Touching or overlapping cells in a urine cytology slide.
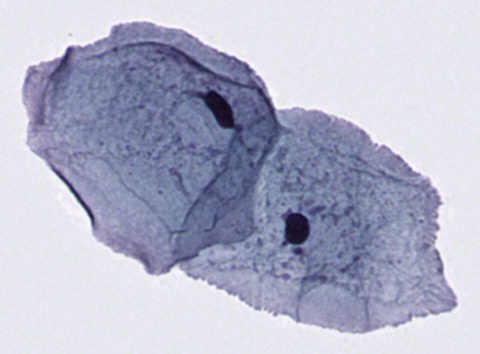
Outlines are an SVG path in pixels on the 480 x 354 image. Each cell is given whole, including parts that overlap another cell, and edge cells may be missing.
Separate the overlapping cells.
2 superficial squamous cells.
Superficial squamous cell at d="M122 23L105 39L83 47H71L61 58L37 63L27 69L22 87V102L30 119L26 141L33 152L48 163L74 193L90 216L92 231L98 240L122 255L138 259L150 274L164 275L197 256L206 247L238 243L254 229L256 190L262 167L280 136V121L267 86L244 62L206 46L186 31L166 29L154 23Z"
Superficial squamous cell at d="M174 238L177 263L180 269L193 279L210 283L258 311L290 316L304 325H315L343 333H369L382 327H398L417 317L452 311L458 303V297L446 282L442 257L436 249L438 209L442 199L432 183L409 168L408 163L394 151L373 144L362 129L350 121L316 109L277 111L270 119L254 123L243 130L234 143L226 165L197 198Z"